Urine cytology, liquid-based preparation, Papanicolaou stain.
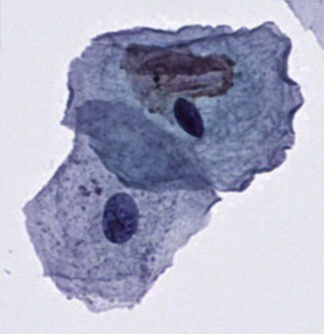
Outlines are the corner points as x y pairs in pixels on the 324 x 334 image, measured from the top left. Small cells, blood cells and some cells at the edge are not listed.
Superficial squamous epithelial cell at [292 41 272 21 266 21 258 27 241 29 226 25 186 25 177 31 137 27 102 33 68 67 68 105 62 123 76 132 78 137 82 137 101 162 128 187 149 191 243 191 252 183 256 173 279 167 285 161 288 149 294 145 296 139 292 119 294 113 303 105 304 97 299 84 289 77 286 71]
Superficial squamous epithelial cell at [111 101 95 101 82 109 74 127 76 141 72 151 44 189 30 199 22 210 26 217 28 235 49 278 64 296 80 299 95 313 119 307 130 309 141 302 157 278 171 265 176 252 186 245 194 233 207 225 210 209 218 198 218 191 207 173 190 155 187 144 179 134 152 122 133 107]
Cells identified: 2 superficial squamous cells.